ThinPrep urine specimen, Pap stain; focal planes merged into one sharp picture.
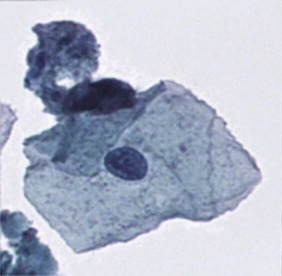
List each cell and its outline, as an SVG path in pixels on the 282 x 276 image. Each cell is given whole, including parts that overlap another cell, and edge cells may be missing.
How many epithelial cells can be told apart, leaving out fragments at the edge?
In this view: 2 urothelial cells and 1 superficial squamous cell.
1. Urothelial cell: d="M44 83L39 91L43 107L55 115H70L68 113L73 106V96L69 89L61 83Z"
2. Urothelial cell: d="M140 97L133 87L122 81H82L68 91L62 114L66 117L96 119L120 110H130L139 103Z"
3. Superficial squamous epithelial cell: d="M263 174L254 157L239 144L223 118L210 105L172 80H161L139 93L133 102L108 112H83L63 118L37 136L27 138L23 143L29 159L23 176V192L28 203L73 252L81 254L109 244L127 242L139 234L155 230L160 223L170 218H184L194 222L213 220L237 208L260 183Z"